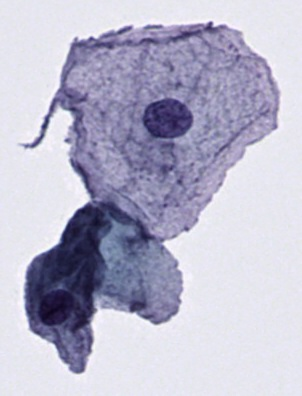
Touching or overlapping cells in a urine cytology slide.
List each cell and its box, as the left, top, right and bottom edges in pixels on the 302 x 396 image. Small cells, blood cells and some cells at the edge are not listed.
1. Superficial squamous cell: left=57, top=24, right=281, bottom=242
2. Superficial squamous cell: left=58, top=198, right=183, bottom=324
3. Superficial squamous cell: left=25, top=232, right=103, bottom=374
3 superficial squamous cells.